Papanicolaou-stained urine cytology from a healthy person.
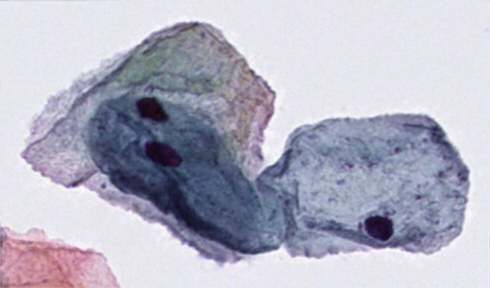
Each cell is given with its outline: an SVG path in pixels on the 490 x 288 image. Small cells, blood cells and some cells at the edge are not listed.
1. Superficial squamous epithelial cell: d="M33 120L31 139L21 155L31 168L49 180L67 188H77L84 185L95 171H101L109 176L117 188L147 198L165 210L200 216L223 230L239 248L245 251L255 248L262 228L263 203L251 180L265 166L263 136L275 109V93L259 74L254 73L246 59L227 42L223 34L210 24L180 22L156 31L137 48L108 58L95 72L81 74L68 89L51 97L42 113Z"
2. Superficial squamous epithelial cell: d="M92 111L86 124L84 143L99 169L122 198L146 217L156 221L185 250L211 262L238 263L273 251L285 243L292 225L290 200L281 192L252 178L237 164L211 117L198 104L188 99L140 91L112 96Z"
3. Superficial squamous epithelial cell: d="M439 124L423 114H384L369 118H331L300 126L292 131L279 160L260 175L255 186L259 198L273 206L281 215L285 252L293 258H327L336 254L385 248L432 254L457 238L465 222L469 170Z"
In this view: 3 superficial squamous cells.